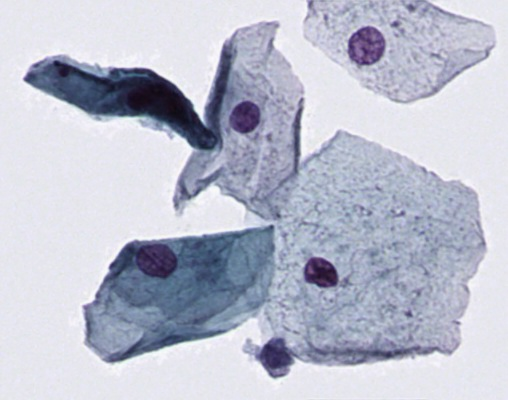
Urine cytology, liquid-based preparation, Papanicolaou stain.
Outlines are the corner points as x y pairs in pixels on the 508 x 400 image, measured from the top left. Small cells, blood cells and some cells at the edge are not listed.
- [28 68 24 75 28 86 84 110 94 120 103 122 133 116 140 118 150 128 166 128 187 139 194 152 174 191 172 203 178 212 211 181 220 152 220 138 201 121 192 102 166 78 143 68 104 68 76 62 60 54 42 58]: superficial squamous epithelial cell
- [275 21 242 27 224 42 214 82 204 106 204 122 213 137 208 152 215 155 216 168 206 184 195 184 187 177 179 180 174 198 176 211 181 212 194 196 211 183 242 203 260 220 276 218 289 200 300 165 300 116 304 107 304 90 286 58 274 46 278 33 278 24]: superficial squamous epithelial cell
- [255 197 250 205 252 214 269 222 264 228 265 254 258 269 258 280 264 290 264 303 258 319 260 332 265 339 282 340 296 360 318 366 359 366 430 354 448 356 457 351 462 341 460 319 470 301 467 282 474 276 486 254 480 202 473 189 462 182 446 182 394 151 350 132 339 131 306 156 291 178 265 189]: superficial squamous epithelial cell
- [272 230 267 226 255 226 207 236 134 240 128 243 109 266 94 300 84 308 86 345 104 361 121 362 172 344 216 336 244 324 260 310 270 290 274 274]: superficial squamous epithelial cell
Cells identified: 4 superficial squamous cells.